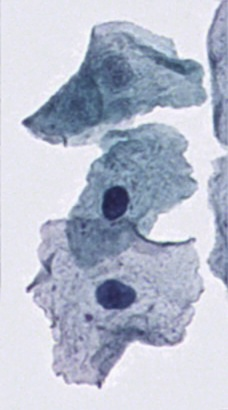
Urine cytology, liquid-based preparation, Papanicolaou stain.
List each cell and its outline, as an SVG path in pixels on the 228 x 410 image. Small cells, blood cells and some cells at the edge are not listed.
1. Superficial squamous cell: d="M202 66L190 59L180 58L174 43L168 38L153 35L136 24L127 21L100 23L91 33L88 53L80 71L40 111L25 119L24 126L46 143L71 147L94 143L105 151H112L127 136L128 131L121 127L136 115L157 107L182 109L202 105L206 99L202 88Z"
2. Superficial squamous cell: d="M170 126L164 123H147L131 131H124L118 134L90 165L83 193L68 218L62 219L66 246L79 265L96 267L126 251L132 243L151 231L160 214L191 197L198 190L200 183L184 155L188 143Z"
3. Superficial squamous cell: d="M76 209L67 219H51L41 225L40 243L36 249L40 268L28 287V294L50 321L54 341L52 371L72 385L102 387L109 372L130 344L138 341L155 347H169L184 341L190 321L196 313L194 307L204 289V283L200 274V257L192 241H154L144 237L137 221L130 217H104L91 211Z"
In this view: 3 superficial squamous cells.